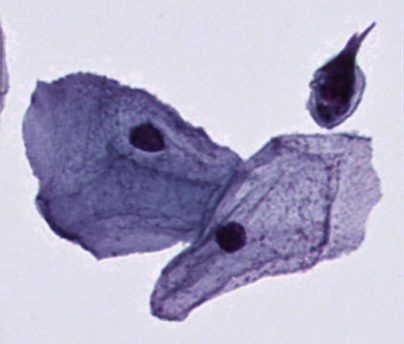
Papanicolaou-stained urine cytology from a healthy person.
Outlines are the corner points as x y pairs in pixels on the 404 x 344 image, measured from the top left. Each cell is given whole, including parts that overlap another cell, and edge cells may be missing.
Superficial squamous cell at [36 85 22 122 22 138 32 172 40 180 40 190 36 196 37 210 54 232 102 260 137 252 157 252 196 241 226 206 246 176 246 164 238 154 226 146 216 144 203 129 188 123 175 109 146 90 130 88 104 76 84 72]
Superficial squamous cell at [371 141 365 136 354 136 341 130 283 134 267 141 247 159 236 178 223 190 214 204 206 232 164 266 150 296 150 314 166 322 183 322 200 304 248 286 262 277 305 272 322 260 334 260 353 252 363 243 366 218 382 197 380 180 372 168]
In this view: 2 superficial squamous cells.